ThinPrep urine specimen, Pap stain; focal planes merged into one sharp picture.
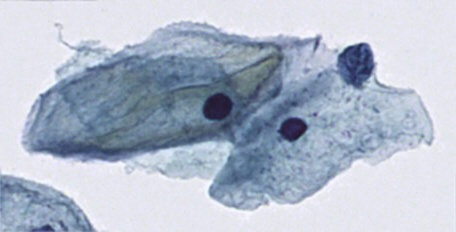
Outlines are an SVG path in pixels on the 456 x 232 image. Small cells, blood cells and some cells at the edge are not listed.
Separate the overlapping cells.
In this view: 2 superficial squamous cells.
- d="M322 40L317 36H274L258 40L224 33L203 22L183 20L164 26L146 42L129 46L113 56H109L98 42H86L77 48L76 59L63 69L64 76L60 82L35 102L28 114L22 144L30 154H48L78 162L130 160L162 148H181L204 142H227L239 146L246 141V130L252 116L262 106L279 97L291 69L310 68L313 54Z": superficial squamous cell
- d="M420 96L409 88H392L373 78L355 82L347 78L337 66L318 68L299 78L279 79L275 76H264L253 83L248 91L242 114L232 128L234 148L213 182L210 195L220 204L238 210H256L268 202L298 204L358 160L380 164L397 152L433 143L434 127Z": superficial squamous cell